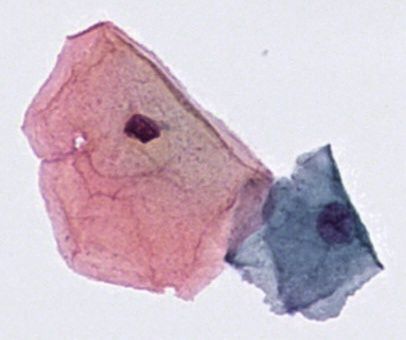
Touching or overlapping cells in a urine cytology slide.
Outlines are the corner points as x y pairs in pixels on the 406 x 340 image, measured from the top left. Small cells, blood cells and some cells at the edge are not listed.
Superficial squamous cell at [95 23 65 40 52 72 29 104 21 126 32 150 41 159 39 191 43 196 45 210 51 218 57 248 71 270 89 280 155 294 175 292 181 300 191 302 218 277 241 245 265 226 271 211 275 179 238 135 217 117 202 109 189 96 181 82 154 53 128 37 114 23]
Superficial squamous cell at [329 144 323 144 295 160 293 174 273 183 263 195 255 196 244 192 237 204 227 261 245 282 256 285 267 295 271 312 281 316 301 314 309 320 331 320 338 315 347 297 383 268 375 254 365 224 361 222 341 182 339 168]
In this view: 2 superficial squamous cells.